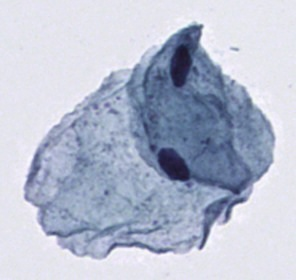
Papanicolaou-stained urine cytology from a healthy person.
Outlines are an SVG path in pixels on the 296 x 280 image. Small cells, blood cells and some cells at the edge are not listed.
1. Superficial squamous epithelial cell: d="M190 24L168 38L160 48H153L145 53L130 74L128 98L132 107L139 154L161 176L170 180H194L220 188H246L256 182L271 166L274 134L271 128H265L260 124L256 109L246 91L225 77L200 46L201 25Z"
2. Superficial squamous epithelial cell: d="M211 81L199 80L178 85L158 68L138 66L130 70H118L107 77L96 92L66 114L40 142L24 185V197L38 207V223L44 232L54 236L66 251L100 260L116 248H142L158 254H185L202 247L210 231L218 224H226L232 216V210L249 198L252 185L258 178V172L244 159L238 148V120Z"
2 superficial squamous cells.